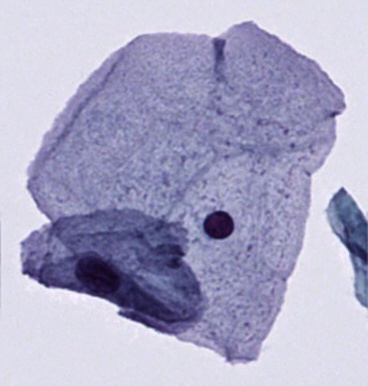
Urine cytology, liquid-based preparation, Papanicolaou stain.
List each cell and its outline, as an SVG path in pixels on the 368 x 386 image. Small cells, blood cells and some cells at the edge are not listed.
- d="M250 21L230 27L220 37L195 33L140 35L111 54L80 85L56 118L26 175L29 192L43 213L51 218L55 235L70 251L80 255H97L126 270L135 280L152 290L173 335L188 343L212 349L221 354L228 363L236 365L257 359L261 345L280 311L288 278L296 267L304 245L306 221L312 204L310 175L322 167L336 141L334 117L346 109L343 93L318 63L300 55L282 39L266 33Z": superficial squamous cell
- d="M23 243L20 265L25 275L45 286L63 287L103 297L117 304L126 316L162 333L180 337L199 319L206 308V297L200 282L186 261L188 233L179 223L156 219L128 209L80 213L56 219L28 236Z": superficial squamous cell
2 superficial squamous cells.